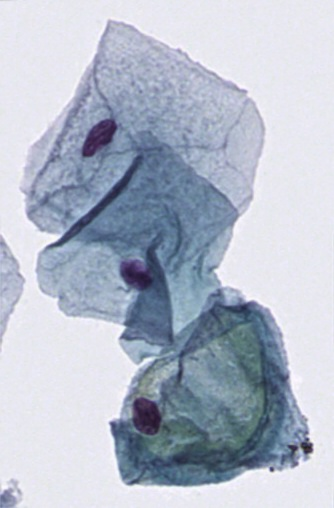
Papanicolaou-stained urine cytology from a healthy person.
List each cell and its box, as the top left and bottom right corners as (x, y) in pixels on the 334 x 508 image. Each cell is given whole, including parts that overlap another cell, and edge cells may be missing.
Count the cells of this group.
3 superficial squamous cells.
Superficial squamous epithelial cell at (21, 20), (265, 258)
Superficial squamous epithelial cell at (35, 136), (241, 362)
Superficial squamous epithelial cell at (109, 288), (313, 486)